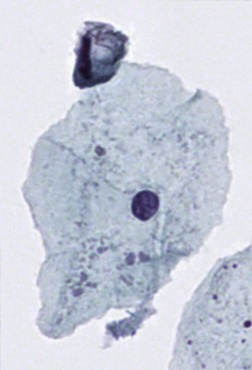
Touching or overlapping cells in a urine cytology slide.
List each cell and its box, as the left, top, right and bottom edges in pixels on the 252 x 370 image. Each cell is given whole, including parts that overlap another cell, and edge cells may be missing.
Superficial squamous cells: left=22, top=63, right=232, bottom=339; left=172, top=249, right=252, bottom=369
2 superficial squamous cells.